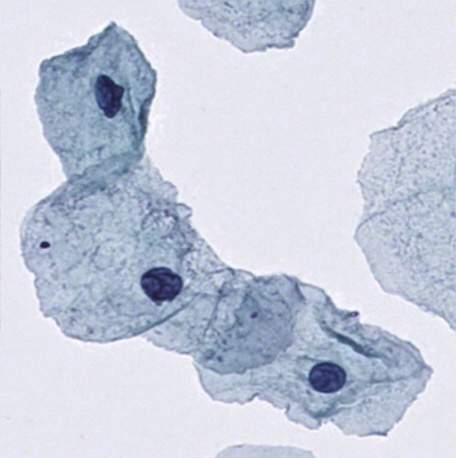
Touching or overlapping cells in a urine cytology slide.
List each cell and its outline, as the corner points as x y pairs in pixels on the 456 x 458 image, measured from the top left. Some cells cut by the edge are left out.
1. Superficial squamous epithelial cell: [115 23 90 37 84 45 46 59 38 69 40 81 34 92 34 103 45 139 60 157 68 180 85 191 107 186 130 171 145 157 144 137 148 127 148 115 156 95 155 71 129 32]
2. Superficial squamous epithelial cell: [20 225 20 251 25 265 34 275 40 311 56 321 63 333 72 339 88 343 109 343 142 335 161 349 180 355 192 355 199 364 223 373 241 373 259 367 282 353 292 340 298 303 291 284 271 277 257 278 249 271 227 266 196 231 192 224 192 209 179 201 176 185 161 176 156 165 146 155 122 155 111 158 78 177 68 179 55 192 35 204]
3. Superficial squamous epithelial cell: [219 300 194 349 198 381 206 393 220 403 239 405 262 399 282 409 290 421 306 428 318 429 326 423 332 423 350 435 386 435 414 403 432 376 431 367 410 342 398 339 380 327 363 323 358 319 356 311 336 306 322 288 304 283 292 275 274 273 252 277 240 289]
Cells identified: 3 superficial squamous cells.